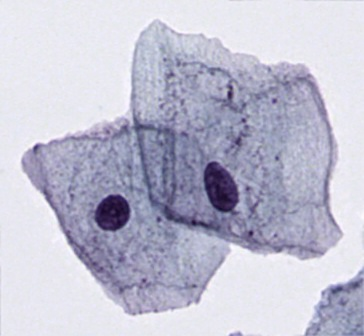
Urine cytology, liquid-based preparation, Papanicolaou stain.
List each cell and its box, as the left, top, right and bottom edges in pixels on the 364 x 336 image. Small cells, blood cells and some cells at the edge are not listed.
Superficial squamous cells: left=130, top=20, right=344, bottom=260; left=22, top=116, right=232, bottom=316
In this view: 2 superficial squamous cells.